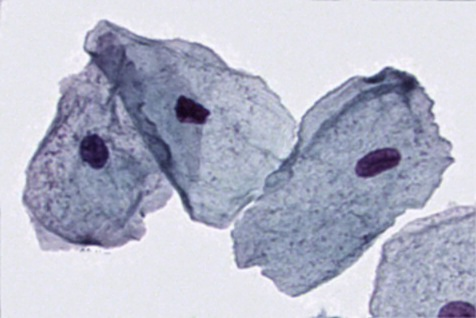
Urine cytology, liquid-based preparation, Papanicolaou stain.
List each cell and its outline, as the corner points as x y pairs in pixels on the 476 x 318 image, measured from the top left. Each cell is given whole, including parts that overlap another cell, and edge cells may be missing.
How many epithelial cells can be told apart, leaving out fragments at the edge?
In this view: 3 superficial squamous cells.
Superficial squamous cell at [86 36 85 51 112 85 141 140 179 195 186 213 194 220 211 227 228 227 246 205 276 193 289 181 300 143 300 127 265 80 253 73 230 68 208 46 183 39 158 41 138 37 109 21 100 22]
Superficial squamous cell at [126 63 110 65 100 59 93 59 83 70 60 82 60 101 56 107 56 117 26 171 26 187 22 193 22 203 31 217 38 243 44 251 67 251 72 247 90 245 112 249 142 239 146 233 144 215 168 202 177 182 194 162 194 155 182 157 172 147 150 114 148 95 140 73]
Superficial squamous cell at [411 74 388 67 370 77 353 77 305 112 295 147 284 163 270 173 259 197 242 211 234 223 234 261 240 268 258 267 282 293 300 297 354 265 379 235 395 224 402 213 424 205 439 187 447 168 453 166 454 158 451 143 443 138 434 119 434 102]